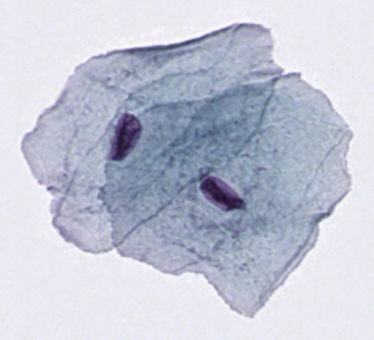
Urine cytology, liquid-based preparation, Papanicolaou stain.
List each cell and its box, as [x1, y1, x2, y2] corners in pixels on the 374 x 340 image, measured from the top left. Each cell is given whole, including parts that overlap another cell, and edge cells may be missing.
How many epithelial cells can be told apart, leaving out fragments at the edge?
In this view: 2 superficial squamous cells.
Superficial squamous cells: [21, 24, 285, 254]; [103, 72, 352, 318]